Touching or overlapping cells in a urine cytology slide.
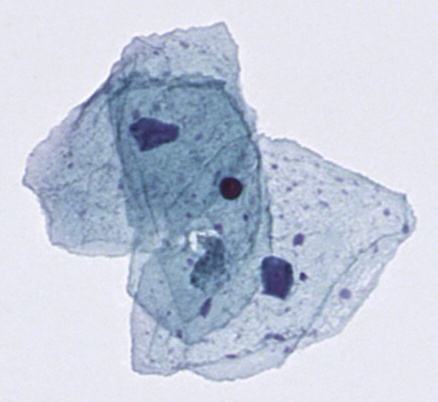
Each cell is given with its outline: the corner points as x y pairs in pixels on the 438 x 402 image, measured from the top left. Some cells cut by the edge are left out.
- [225 23 136 37 126 47 98 92 74 108 65 121 60 122 45 141 32 150 25 166 23 185 38 196 48 238 53 245 85 257 124 257 133 251 148 251 161 241 174 241 190 231 209 227 216 210 231 199 232 180 243 179 257 169 257 115 244 101 239 84 239 53]: superficial squamous epithelial cell
- [409 201 404 195 339 167 291 139 270 139 258 135 244 137 227 143 205 157 183 148 164 149 149 154 129 173 129 201 131 208 139 216 167 230 170 237 151 253 137 255 127 279 127 295 133 299 129 319 133 371 143 375 171 375 179 371 191 371 212 381 238 381 276 369 287 361 293 351 335 337 344 330 357 309 370 296 400 244 414 231 417 219]: superficial squamous epithelial cell
2 superficial squamous cells.